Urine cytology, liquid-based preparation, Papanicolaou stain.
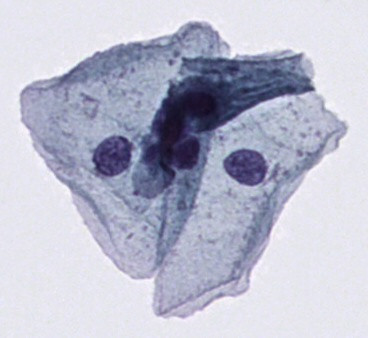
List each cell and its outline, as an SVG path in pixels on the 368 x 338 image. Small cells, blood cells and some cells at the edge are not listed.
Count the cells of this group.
In this view: 3 superficial squamous cells.
Superficial squamous cell at d="M313 63L303 49L270 56L221 58L205 54L196 59H181L177 63L167 91L166 112L178 126L205 138L203 134L221 129L264 101L316 92Z"
Superficial squamous cell at d="M204 21L186 23L173 35L108 48L88 57L60 77L30 83L20 95V115L32 136L36 153L44 159L53 174L70 188L80 215L107 256L118 268L135 279L153 278L184 231L196 203L206 163V145L203 139L191 135L192 117L194 116L199 121L200 130L204 131L229 120L238 111L233 101L226 96L213 95L208 82L202 77L207 64L228 57V47Z"
Superficial squamous cell at d="M303 55H297L287 63H259L247 68L237 66L232 61L208 64L174 83L152 121L156 144L149 151L148 160L169 168L172 177L163 195L164 211L158 237L160 263L152 293V310L157 316L185 319L219 299L245 293L250 285V273L264 253L270 233L282 215L284 206L306 173L333 152L347 133L348 125L327 109L322 95L314 89L311 69Z"